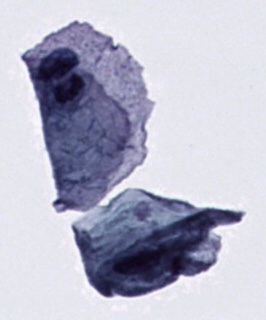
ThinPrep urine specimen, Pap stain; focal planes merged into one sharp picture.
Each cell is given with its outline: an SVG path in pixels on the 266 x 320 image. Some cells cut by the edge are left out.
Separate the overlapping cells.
In this view: 2 superficial squamous cells.
1. Superficial squamous cell: d="M71 22L63 29L49 34L44 41L24 53L23 60L29 68L31 82L35 86L41 106L43 136L57 190L55 209L61 212H85L100 203L111 188L125 180L145 160V124L153 112V102L147 94L141 64L126 47L112 41L87 22Z"
2. Superficial squamous cell: d="M73 237L81 252L85 274L98 293L108 298H140L164 289L183 276L201 274L211 268L219 258L223 240L217 231L240 221L243 212L219 208L203 210L185 200L149 194L141 188H129L119 192L107 204L78 217L73 224Z"